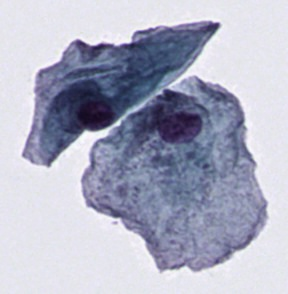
Urine cytology, liquid-based preparation, Papanicolaou stain.
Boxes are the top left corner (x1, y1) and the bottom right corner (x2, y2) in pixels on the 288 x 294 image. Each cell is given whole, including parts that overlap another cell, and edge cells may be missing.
- x1=22, y1=21, x2=219, y2=167: superficial squamous epithelial cell
- x1=80, y1=75, x2=268, y2=271: superficial squamous epithelial cell
Cells identified: 2 superficial squamous cells.